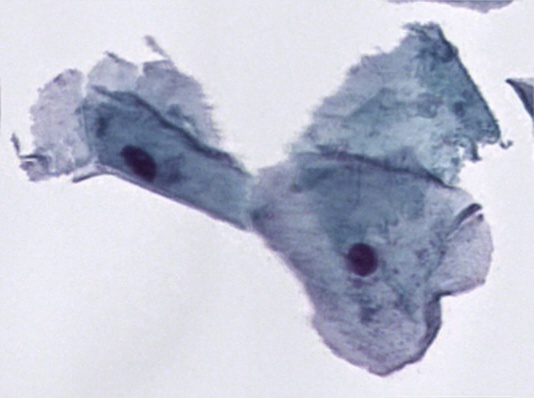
ThinPrep urine specimen, Pap stain; focal planes merged into one sharp picture.
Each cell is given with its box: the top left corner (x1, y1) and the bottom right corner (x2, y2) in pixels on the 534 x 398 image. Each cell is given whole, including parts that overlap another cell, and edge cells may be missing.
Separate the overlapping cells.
Cells identified: 3 superficial squamous cells.
Superficial squamous cells: x1=77, y1=55, x2=257, y2=231; x1=273, y1=22, x2=502, y2=238; x1=251, y1=149, x2=493, y2=377